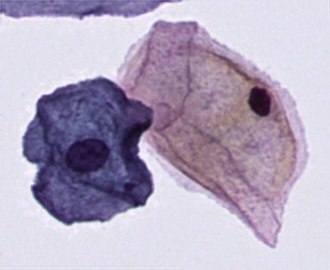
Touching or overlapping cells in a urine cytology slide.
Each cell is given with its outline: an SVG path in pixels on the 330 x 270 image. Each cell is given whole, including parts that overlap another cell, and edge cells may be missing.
1. Superficial squamous cell: d="M155 22L149 33L129 50L117 76L125 97L123 113L126 122L144 132L149 151L171 169L173 178L188 191H200L239 217L260 242L268 247H275L287 198L309 161L305 128L295 99L278 82L217 42L199 24L193 21Z"
2. Superficial squamous cell: d="M103 77L65 85L54 90L51 95L40 98L37 101V113L27 127L21 145L27 161L39 167L31 189L33 196L52 216L68 225L85 221L103 223L128 209L145 205L153 193L150 169L139 157V141L151 125V113L147 106L131 100L113 81Z"
2 superficial squamous cells.